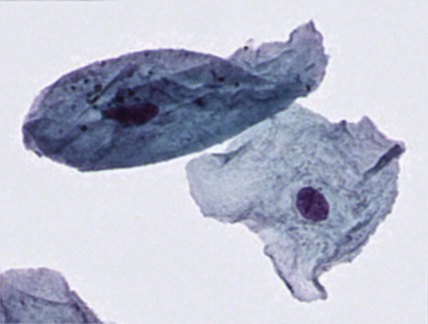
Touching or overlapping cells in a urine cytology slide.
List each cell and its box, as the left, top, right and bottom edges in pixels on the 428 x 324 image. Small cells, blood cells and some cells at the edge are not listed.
Superficial squamous cell at left=22, top=23, right=328, bottom=172
Superficial squamous cell at left=186, top=96, right=404, bottom=302
Cells identified: 2 superficial squamous cells.